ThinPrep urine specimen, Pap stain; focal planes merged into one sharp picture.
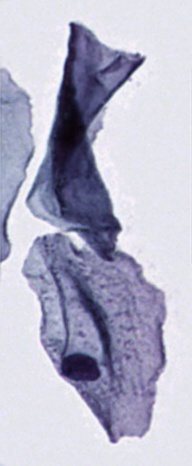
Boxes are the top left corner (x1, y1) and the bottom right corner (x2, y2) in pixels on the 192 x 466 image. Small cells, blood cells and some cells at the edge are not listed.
1. Superficial squamous cell: x1=26, y1=23, x2=144, y2=259
2. Superficial squamous cell: x1=22, y1=233, x2=166, y2=443
2 superficial squamous cells.